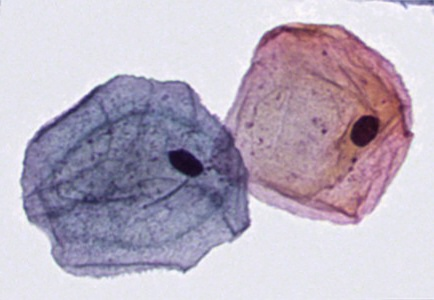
Papanicolaou-stained urine cytology from a healthy person.
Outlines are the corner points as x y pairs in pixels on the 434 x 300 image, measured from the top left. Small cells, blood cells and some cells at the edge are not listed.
1. Superficial squamous epithelial cell: [287 22 274 27 257 42 251 66 239 84 236 98 223 122 223 139 217 154 217 165 228 178 241 183 251 198 308 220 319 220 338 226 355 226 375 210 413 144 411 94 397 68 343 25]
2. Superficial squamous epithelial cell: [113 77 89 92 71 109 43 125 30 139 21 174 23 208 27 218 51 238 51 250 56 263 74 276 110 278 147 270 186 272 217 244 231 242 242 235 250 225 245 163 229 131 205 108 199 94 189 84 179 80 159 82 141 76]
In this view: 2 superficial squamous cells.